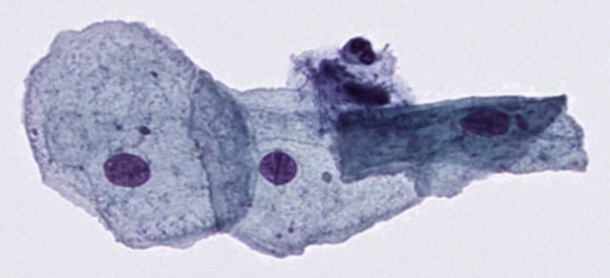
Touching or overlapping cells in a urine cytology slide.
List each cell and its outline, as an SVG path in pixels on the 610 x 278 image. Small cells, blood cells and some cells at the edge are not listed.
Superficial squamous cell at d="M317 70V79L324 95L338 105L383 107L391 100L383 86L363 81L354 74L349 64L341 59H326Z"
Superficial squamous cell at d="M59 33L49 53L36 62L26 77L25 95L21 105V121L44 183L98 218L119 243L133 249L159 246L186 249L217 231L233 232L250 209L257 175L253 163V134L235 92L211 79L170 38L139 21H102L83 30Z"
Superficial squamous cell at d="M311 51L294 56L287 84L283 87L235 91L211 79L205 71H200L189 99L187 125L207 173L217 229L223 233H233L253 250L273 257L300 255L309 245L343 243L360 231L413 207L425 196L417 174L401 155L396 119L359 107H347L335 100L327 89V64L315 62Z"
Superficial squamous cell at d="M589 158L583 148L581 126L567 113L569 104L565 95L464 97L427 105L352 107L345 109L337 121L335 151L342 174L353 181L382 175H404L421 197H453L469 184L497 173H581L587 169Z"
In this view: 4 superficial squamous cells.